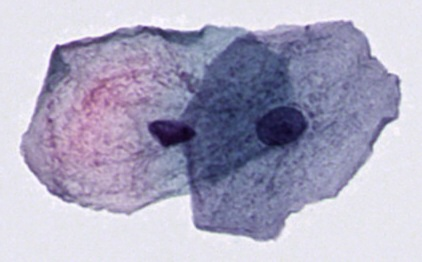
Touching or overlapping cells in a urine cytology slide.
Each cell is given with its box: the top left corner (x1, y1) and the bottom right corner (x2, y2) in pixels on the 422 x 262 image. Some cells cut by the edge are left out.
Superficial squamous cells: x1=21, y1=25, x2=305, y2=215; x1=181, y1=21, x2=401, y2=241
2 superficial squamous cells.